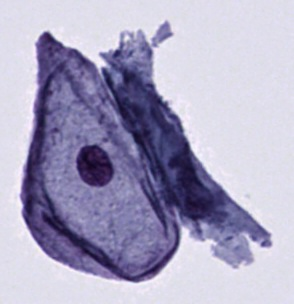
ThinPrep urine specimen, Pap stain; focal planes merged into one sharp picture.
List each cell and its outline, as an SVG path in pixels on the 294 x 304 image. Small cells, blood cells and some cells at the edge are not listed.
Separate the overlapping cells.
Cells identified: 2 superficial squamous cells.
Superficial squamous epithelial cell at d="M43 32L37 40L39 65L37 94L33 107V134L21 182L22 212L26 226L38 245L61 264L104 278L145 282L160 273L172 258L181 242V230L167 176L145 138L141 111L111 79L107 70L97 69L84 55L73 48L65 47L51 33Z"
Superficial squamous epithelial cell at d="M126 30L111 47L102 49L97 60L104 90L118 122L147 166L169 217L196 239L209 245L226 267L241 266L269 242L271 233L264 224L252 219L235 201L231 192L202 168L196 156V144L188 127L157 94V74L150 35L138 30Z"